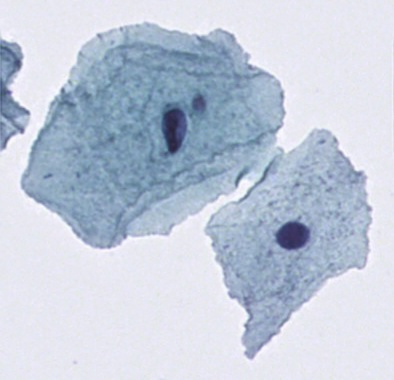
ThinPrep urine specimen, Pap stain; focal planes merged into one sharp picture.
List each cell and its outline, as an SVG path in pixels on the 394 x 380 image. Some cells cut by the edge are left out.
Superficial squamous cell at d="M229 31L217 29L210 34L196 36L164 30L150 22L107 30L91 38L80 49L66 85L49 106L44 125L31 149L29 164L21 179V186L26 194L61 216L71 230L91 247L115 248L128 236L169 234L177 224L217 197L234 191L243 177L263 173L281 152L277 146V134L285 118L283 89L277 79L250 62Z"
Superficial squamous cell at d="M325 129L313 131L288 152L279 150L257 184L239 200L223 204L205 226V232L213 243V254L221 266L225 288L230 296L247 310L243 352L249 360L279 332L289 316L315 295L328 279L347 270L363 267L369 257L367 233L373 213L367 201V178L351 166L340 150L336 137Z"
2 superficial squamous cells.